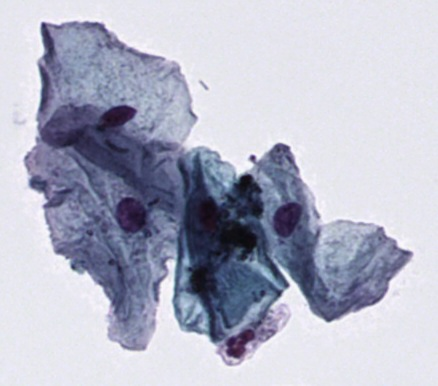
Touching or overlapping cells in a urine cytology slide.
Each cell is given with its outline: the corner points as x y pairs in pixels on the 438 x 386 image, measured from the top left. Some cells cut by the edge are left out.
Superficial squamous epithelial cell at [42 23 44 56 40 59 40 68 45 81 45 94 38 123 44 141 62 150 82 149 101 165 115 169 126 183 144 199 162 209 172 222 178 225 186 223 196 212 200 201 208 195 210 185 203 183 191 155 183 148 184 142 199 123 199 118 191 112 191 96 182 80 178 61 132 48 109 28 98 23]
Superficial squamous epithelial cell at [60 107 55 110 51 120 40 132 37 143 25 159 27 182 47 197 43 211 53 251 68 256 75 273 88 271 111 300 112 305 107 313 108 339 117 341 122 350 148 350 155 329 161 286 169 273 167 261 178 258 182 252 182 230 174 213 179 186 164 172 158 157 129 131 121 119 97 106]
Superficial squamous epithelial cell at [282 142 247 172 246 177 251 178 261 191 263 225 272 252 291 272 300 292 310 299 313 312 327 322 332 322 383 298 391 279 407 264 412 253 401 251 397 241 387 236 383 226 372 226 364 221 353 220 334 221 320 226 315 199 297 169 290 146]
Cells identified: 3 superficial squamous cells.